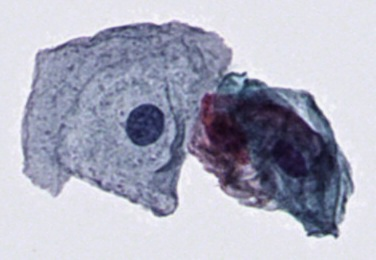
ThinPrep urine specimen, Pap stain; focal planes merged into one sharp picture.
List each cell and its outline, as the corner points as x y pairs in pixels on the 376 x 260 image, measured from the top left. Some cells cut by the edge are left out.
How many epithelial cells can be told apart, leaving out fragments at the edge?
In this view: 2 superficial squamous cells.
1. Superficial squamous cell: [224 40 214 32 183 22 143 22 106 28 88 38 68 40 58 47 40 51 34 60 32 89 22 118 22 171 27 179 49 195 57 196 71 177 80 178 92 186 136 202 157 216 172 214 178 205 178 178 186 152 191 152 202 134 204 124 226 112 228 98 222 93 221 86 228 75 232 52]
2. Superficial squamous cell: [224 78 216 97 218 122 226 133 250 152 268 207 290 213 303 226 305 235 310 239 338 239 348 203 356 192 356 174 352 165 343 158 332 125 315 105 311 94 290 86 272 88 265 81 248 79 240 71]